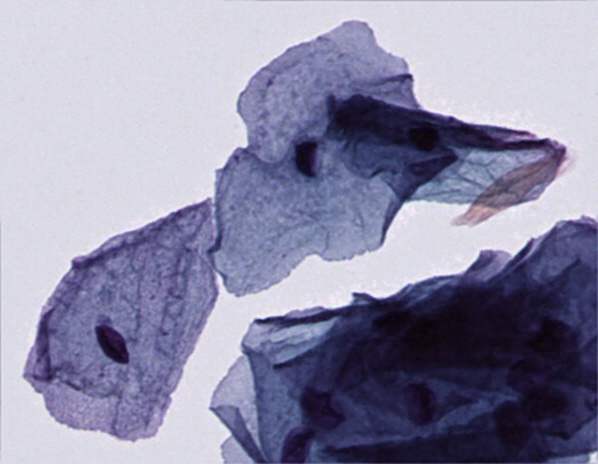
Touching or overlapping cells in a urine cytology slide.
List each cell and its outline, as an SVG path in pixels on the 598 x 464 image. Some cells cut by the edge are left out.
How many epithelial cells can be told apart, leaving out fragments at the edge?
4 superficial squamous cells.
1. Superficial squamous cell: d="M327 128L337 144L339 159L353 174L382 181L400 202L428 200L441 204H469L467 212L459 219L460 223L467 225L483 222L511 206L538 199L569 159V152L563 144L553 140H541L523 130L473 126L455 118L425 112L415 106L384 101L366 92L338 102L333 107Z"
2. Superficial squamous cell: d="M365 22L351 20L319 38L289 48L254 75L237 101V112L247 126L249 145L247 148L234 151L215 176V222L219 231V244L212 258L227 290L236 296H249L279 283L299 262L311 254H317L329 262H340L363 252L377 250L385 238L395 212L408 198L413 182V131L417 116L413 79L403 59L387 54L378 47L371 26Z"
3. Superficial squamous cell: d="M211 202L185 206L139 230L118 234L99 246L95 252L73 259L71 269L41 308L36 340L23 369L26 382L42 393L48 413L56 421L78 430H99L126 442L150 438L156 433L171 405V394L181 380L183 366L196 347L219 294V284L211 260L217 244V226Z"
4. Superficial squamous cell: d="M356 308H301L272 318H260L249 326L241 342L244 356L232 365L224 379L217 384L209 400L210 410L232 433V437L221 448V456L225 461L279 464H390L410 461L407 450L412 442L411 438L405 435V425L395 397L376 367L380 351L379 342L368 330Z"